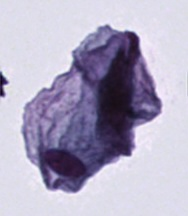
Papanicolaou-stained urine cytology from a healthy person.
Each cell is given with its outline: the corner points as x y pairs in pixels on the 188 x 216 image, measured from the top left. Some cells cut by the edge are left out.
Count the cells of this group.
In this view: 2 superficial squamous cells.
- [134 31 69 55 72 69 88 89 93 101 97 139 123 155 134 155 131 144 132 132 141 124 158 117 162 110 158 86 146 65 141 44]: superficial squamous cell
- [110 24 96 28 80 42 71 54 70 65 48 89 30 100 22 112 20 137 31 167 40 171 43 183 48 188 62 194 78 193 92 174 129 155 137 146 137 137 130 121 133 115 132 102 139 66 140 40 136 35]: superficial squamous cell